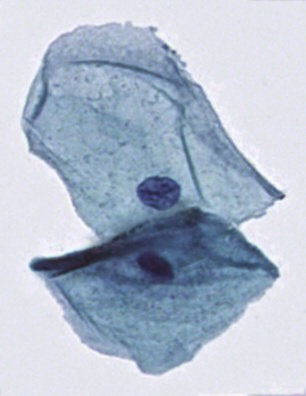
Touching or overlapping cells in a urine cytology slide.
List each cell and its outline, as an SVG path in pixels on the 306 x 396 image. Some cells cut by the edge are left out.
1. Superficial squamous epithelial cell: d="M48 48L40 71L29 88L21 116V127L26 134L30 151L55 168L67 186L78 214L103 240V246L111 252H129L155 244L177 246L191 240H209L226 228L259 217L284 197L282 191L264 179L234 145L204 92L189 76L182 57L165 44L153 28H137L119 22L81 26L62 35Z"
2. Superficial squamous epithelial cell: d="M279 269L240 231L216 215L203 210H191L168 220L139 224L90 248L55 258H33L30 262L32 270L41 276L62 307L66 320L76 335L89 348L107 356L133 360L141 372L151 376H159L189 361L208 342L221 336L240 319L251 302L259 300L279 276Z"
In this view: 2 superficial squamous cells.